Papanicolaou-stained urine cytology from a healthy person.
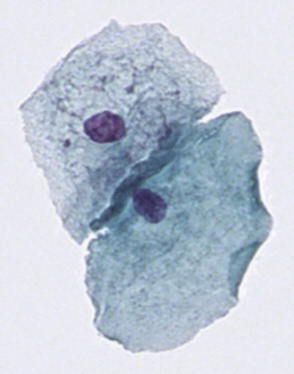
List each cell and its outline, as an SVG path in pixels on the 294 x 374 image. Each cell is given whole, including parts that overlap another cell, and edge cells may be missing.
Superficial squamous epithelial cell at d="M161 23L121 25L111 21L99 33L73 48L66 58L57 63L45 81L21 106L25 139L32 149L36 164L47 177L51 199L66 231L78 241H85L99 229L114 226L129 210L133 193L181 155L199 122L215 109L221 99L222 85L210 66L187 51L180 40Z"
Superficial squamous epithelial cell at d="M239 111L224 113L205 123L171 124L156 149L138 163L128 180L118 189L112 205L103 217L106 231L87 243L85 288L95 307V328L104 337L119 343L128 351H169L181 347L203 328L231 311L239 301V287L248 265L273 229V218L261 201L259 189L262 145L248 117Z"
In this view: 2 superficial squamous cells.